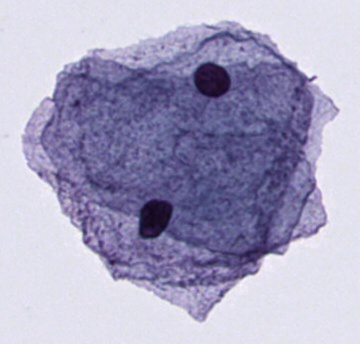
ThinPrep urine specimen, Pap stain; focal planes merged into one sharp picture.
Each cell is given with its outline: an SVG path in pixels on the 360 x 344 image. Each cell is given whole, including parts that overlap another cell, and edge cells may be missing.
Superficial squamous epithelial cell at d="M337 106L303 75L296 64L280 54L274 40L266 34L252 32L230 20L216 24L180 26L165 36L143 40L119 50H93L63 68L56 78L50 108L34 136L33 153L45 177L56 188L61 201L70 209L101 206L116 214L136 219L143 232L152 238H164L234 258H261L266 254L285 253L293 240H304L315 235L327 222L328 216L314 172L322 152V130L329 121L337 117Z"
Superficial squamous epithelial cell at d="M79 62L67 69L60 79L54 113L44 139V149L54 171V189L62 199V212L85 230L87 242L100 254L117 281L133 282L201 321L211 307L225 299L244 279L258 275L270 253L272 230L280 198L295 178L309 143L313 98L301 69L289 63H266L261 68L245 63L214 75H172L135 70L99 59Z"
In this view: 2 superficial squamous cells.